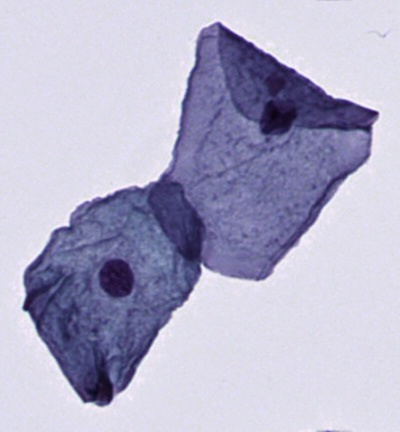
Papanicolaou-stained urine cytology from a healthy person.
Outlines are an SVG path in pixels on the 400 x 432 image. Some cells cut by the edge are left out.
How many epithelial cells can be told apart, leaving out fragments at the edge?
2 superficial squamous cells.
1. Superficial squamous epithelial cell: d="M216 22L206 26L196 40V62L188 78V89L182 102L180 131L174 144L171 164L160 180L144 189V196L158 226L180 254L212 272L260 282L272 274L275 265L314 223L320 210L341 183L366 162L372 148V126L378 116L368 108L330 97L308 78L280 64Z"
2. Superficial squamous epithelial cell: d="M166 178L146 188L129 186L80 204L72 213L67 226L50 234L49 242L24 273V310L33 318L38 336L56 358L66 380L85 402L106 406L132 382L156 334L177 307L187 300L202 275L200 252L204 241L203 224L197 211L184 196V190Z"